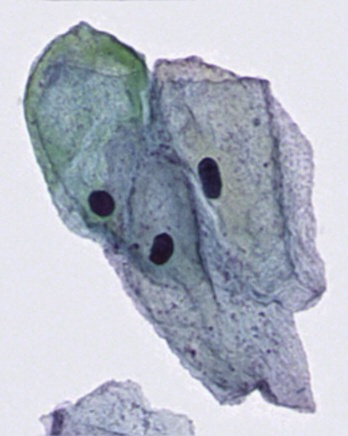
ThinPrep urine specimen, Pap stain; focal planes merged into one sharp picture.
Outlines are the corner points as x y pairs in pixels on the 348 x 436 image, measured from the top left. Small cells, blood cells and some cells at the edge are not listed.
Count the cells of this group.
3 superficial squamous cells.
Superficial squamous cell at [80 22 51 41 34 60 24 90 24 120 51 200 62 222 74 234 98 242 110 256 134 256 161 272 173 271 185 276 197 271 203 272 204 255 209 242 205 212 184 164 168 141 156 87 146 68 146 61 132 46 120 42 107 32 100 32 86 22]
Superficial squamous cell at [158 61 144 92 141 118 116 129 106 144 104 180 120 202 110 232 110 244 114 248 137 254 146 266 164 279 187 284 200 276 209 285 216 300 224 305 276 306 292 314 314 308 326 290 326 271 316 250 318 226 312 209 312 146 273 96 271 85 266 78 238 76 194 56]
Superficial squamous cell at [119 127 104 147 108 182 105 192 106 231 102 251 126 296 138 313 167 343 173 356 197 378 216 404 234 407 253 390 259 390 263 398 276 408 293 410 304 415 313 413 315 401 309 388 310 370 291 312 281 302 261 297 252 290 246 268 224 239 213 215 210 198 188 162 171 146 152 139 137 128]